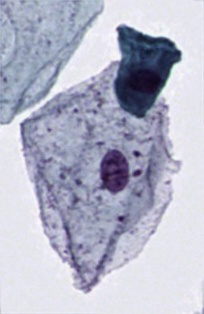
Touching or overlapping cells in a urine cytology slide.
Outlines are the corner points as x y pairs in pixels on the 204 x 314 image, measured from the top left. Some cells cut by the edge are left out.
Superficial squamous cell at [122 25 116 33 122 59 114 81 114 93 125 112 140 117 150 111 172 67 182 55 170 39 150 37 128 25]
Superficial squamous cell at [121 63 111 63 92 79 54 96 23 120 20 127 28 176 36 191 42 227 54 251 69 264 75 288 83 293 92 291 103 276 126 265 142 251 172 201 172 179 182 166 172 155 172 143 168 135 168 107 156 100 160 91 159 85 147 77 128 71]
2 superficial squamous cells.